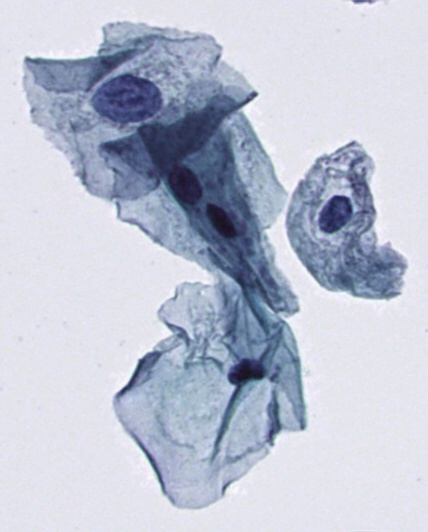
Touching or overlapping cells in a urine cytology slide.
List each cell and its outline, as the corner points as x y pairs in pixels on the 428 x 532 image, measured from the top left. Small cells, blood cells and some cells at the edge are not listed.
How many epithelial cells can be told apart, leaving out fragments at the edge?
4 superficial squamous cells.
- [207 34 170 26 112 22 102 31 102 46 96 56 76 60 24 60 22 83 33 122 44 132 49 143 67 156 72 170 91 194 119 202 143 197 168 173 203 149 216 136 225 121 256 96 248 82 223 62 221 46]: superficial squamous epithelial cell
- [104 146 102 153 114 174 116 214 121 221 138 227 150 240 182 258 236 280 251 297 281 317 290 318 297 313 300 302 276 262 275 250 268 235 280 219 288 194 275 174 270 156 242 114 241 101 233 93 226 90 216 92 175 120 148 121]: superficial squamous epithelial cell
- [352 142 318 157 309 167 304 178 294 188 286 214 286 232 294 254 316 282 327 290 347 292 366 300 391 300 404 289 408 264 397 251 380 244 376 238 376 206 370 189 374 162 361 144]: superficial squamous epithelial cell
- [232 280 220 280 211 284 178 284 174 294 158 308 158 318 169 329 169 333 142 356 132 378 112 402 118 422 150 460 164 496 175 507 184 510 206 508 224 496 228 486 242 478 271 451 280 432 301 432 308 425 298 344 292 330 278 314 265 305 258 294]: superficial squamous epithelial cell